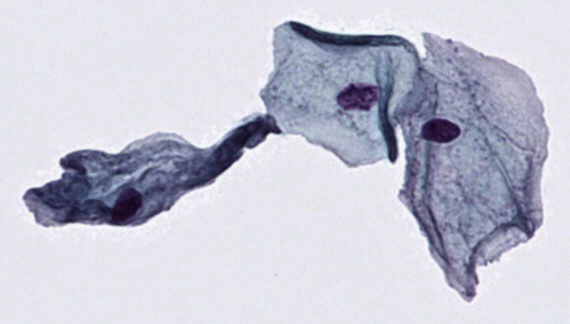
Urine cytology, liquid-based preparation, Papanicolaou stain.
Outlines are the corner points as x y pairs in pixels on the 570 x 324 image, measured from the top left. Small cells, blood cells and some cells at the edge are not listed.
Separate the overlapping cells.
In this view: 3 superficial squamous cells.
Superficial squamous epithelial cell at [273 32 273 72 259 94 277 129 285 134 297 134 307 138 311 144 333 152 352 168 368 166 381 160 395 162 399 156 399 131 418 129 435 112 437 104 435 80 422 62 415 45 408 39 393 34 338 34 315 30 299 22 283 22]
Superficial squamous epithelial cell at [427 34 423 38 427 56 419 62 411 85 395 108 398 126 407 140 405 180 399 200 422 228 429 251 443 270 449 286 464 299 471 300 477 291 477 270 501 258 507 250 530 239 543 222 541 176 547 159 549 128 534 82 521 68 501 58 481 54 461 42]
Superficial squamous epithelial cell at [275 124 269 116 255 114 207 150 195 147 177 134 160 132 135 140 123 152 116 154 95 150 72 152 59 160 61 176 43 186 29 188 23 196 23 202 36 221 43 226 140 226 157 214 169 210 185 192 213 184 244 153 273 132]